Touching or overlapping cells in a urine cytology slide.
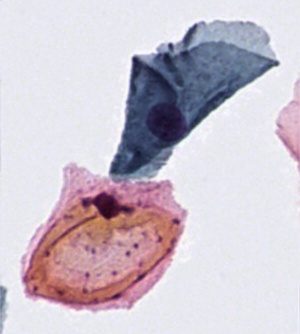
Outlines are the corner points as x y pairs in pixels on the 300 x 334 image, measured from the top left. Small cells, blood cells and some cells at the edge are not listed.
Superficial squamous cell at [267 32 248 21 200 21 191 27 178 44 161 43 154 55 134 56 130 65 124 131 110 167 113 179 129 181 152 179 157 176 171 157 176 143 181 142 233 93 275 68 278 59 270 48]
Superficial squamous cell at [70 163 65 166 64 186 54 211 32 235 20 262 22 287 28 299 48 301 68 309 94 313 126 311 156 287 171 265 184 234 187 211 175 199 174 186 166 179 110 179 90 173 77 163]
Cells identified: 2 superficial squamous cells.